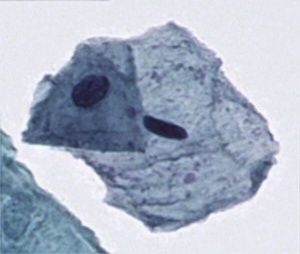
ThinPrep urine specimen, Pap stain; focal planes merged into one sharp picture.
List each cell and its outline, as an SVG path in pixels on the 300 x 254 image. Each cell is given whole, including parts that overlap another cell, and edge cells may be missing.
- d="M130 45L126 41L110 37H93L82 41L60 73L39 82L34 93L28 124L22 135L23 141L33 145L62 147L78 155L87 151H144L150 136L144 123L142 94L136 83L134 56Z": superficial squamous epithelial cell
- d="M170 21L122 42L119 55L110 64L106 88L88 122L68 148L84 159L101 177L108 188V205L136 217L154 233H173L180 228L202 222L216 211L247 201L255 194L273 167L280 150L266 119L223 75L216 53L199 42L191 32Z": superficial squamous epithelial cell
2 superficial squamous cells.